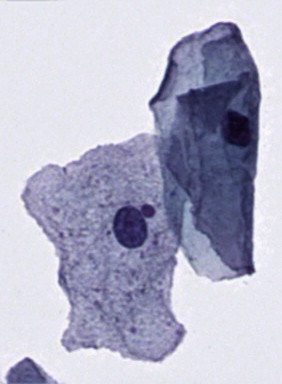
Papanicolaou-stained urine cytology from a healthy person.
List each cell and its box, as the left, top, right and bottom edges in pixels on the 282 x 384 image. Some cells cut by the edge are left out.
Superficial squamous cells: left=149, top=22, right=261, bottom=282; left=21, top=134, right=189, bottom=362
In this view: 2 superficial squamous cells.